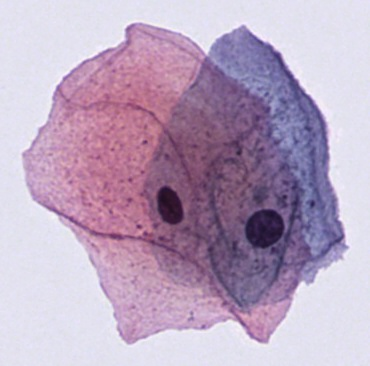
Papanicolaou-stained urine cytology from a healthy person.
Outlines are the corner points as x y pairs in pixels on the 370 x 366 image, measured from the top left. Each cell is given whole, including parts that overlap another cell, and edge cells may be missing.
Superficial squamous cell at [147 23 131 23 125 30 121 44 85 60 66 74 55 87 51 113 46 124 40 128 30 148 23 154 25 179 31 197 41 207 55 213 75 233 89 253 89 259 99 273 101 287 115 308 119 335 125 343 137 343 161 331 203 331 225 321 241 320 247 310 267 297 279 274 279 258 258 253 245 233 247 223 260 211 267 198 277 165 277 152 269 133 264 107 246 88 208 59 195 41 175 31 160 29]
Superficial squamous cell at [239 27 214 42 194 82 173 105 159 135 143 179 153 219 147 243 162 266 174 274 179 270 183 255 193 246 200 248 214 279 236 305 242 326 250 336 258 341 265 341 279 321 274 309 290 302 299 284 309 283 321 270 343 258 347 253 347 236 339 215 339 199 329 180 329 129 326 119 313 99 303 91 280 53 255 37 248 28]
Cells identified: 2 superficial squamous cells.